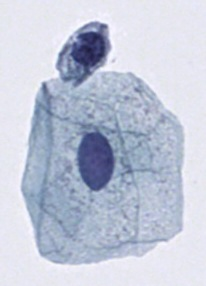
Urine cytology, liquid-based preparation, Papanicolaou stain.
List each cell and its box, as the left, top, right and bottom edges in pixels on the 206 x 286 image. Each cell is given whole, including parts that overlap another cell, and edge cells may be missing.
- left=56, top=21, right=111, bottom=83: urothelial cell
- left=21, top=71, right=185, bottom=265: superficial squamous epithelial cell
Cells identified: 1 superficial squamous cell and 1 urothelial cell.